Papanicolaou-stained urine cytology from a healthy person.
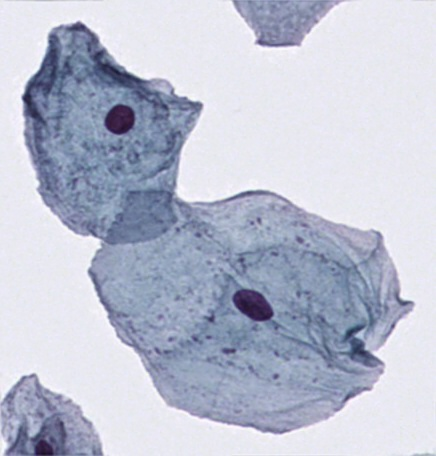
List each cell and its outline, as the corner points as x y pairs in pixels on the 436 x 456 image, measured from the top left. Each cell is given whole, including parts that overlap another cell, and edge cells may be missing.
1. Superficial squamous epithelial cell: [57 26 48 36 48 47 42 66 26 84 22 96 24 140 36 172 38 192 64 226 74 233 94 236 110 244 138 244 153 240 165 233 175 222 178 201 174 192 178 183 180 152 200 118 202 105 178 95 171 83 164 78 144 80 122 68 109 55 97 35 82 23 73 22]
2. Superficial squamous epithelial cell: [101 232 102 243 92 258 88 274 116 336 126 346 135 349 159 394 168 405 192 416 223 424 248 426 263 432 282 434 320 422 336 413 350 398 374 386 384 371 383 363 377 358 377 350 397 321 414 308 412 301 404 300 400 296 396 268 389 258 380 233 326 221 295 206 286 198 266 190 248 190 215 202 185 202 177 199 168 190 138 188 124 198 115 218]
2 superficial squamous cells.